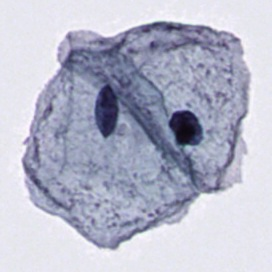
Touching or overlapping cells in a urine cytology slide.
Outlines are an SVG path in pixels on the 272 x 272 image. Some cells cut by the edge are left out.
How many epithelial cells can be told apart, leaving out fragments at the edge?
Cells identified: 2 superficial squamous cells.
Superficial squamous cell at d="M68 35L58 50L62 65L104 80L115 91L125 111L148 136L169 168L182 174L203 194H219L242 182V162L248 150L242 135V123L250 99V71L244 61V47L238 37L230 32L206 26L176 22H153L137 26L113 38H104L83 30Z"
Superficial squamous cell at d="M71 34L60 47L61 68L50 78L36 99L34 119L22 160L26 188L31 201L40 209L59 216L98 247L116 250L121 243L136 234L157 226L180 222L200 192L191 164L172 136L168 108L158 88L134 68L125 53L112 40L92 34V39L87 44H81Z"